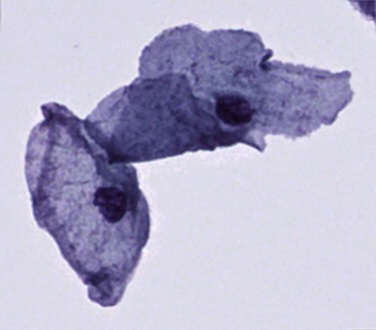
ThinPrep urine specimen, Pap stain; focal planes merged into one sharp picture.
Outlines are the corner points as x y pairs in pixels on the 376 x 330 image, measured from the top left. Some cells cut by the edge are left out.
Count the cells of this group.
Cells identified: 3 superficial squamous cells.
Superficial squamous epithelial cell at [102 143 111 156 135 163 194 151 212 151 230 145 247 145 263 151 268 135 296 139 310 134 320 126 330 124 352 101 352 80 349 73 333 73 316 67 277 61 264 46 262 39 252 31 216 29 205 33 192 24 179 25 161 32 142 52 138 61 138 77 126 89 125 111 116 119]
Superficial squamous epithelial cell at [82 128 102 156 112 162 127 165 252 144 244 137 223 129 218 123 209 98 187 73 178 72 164 73 129 83 96 107]
Superficial squamous epithelial cell at [46 103 42 107 44 121 31 130 26 148 26 183 32 195 34 219 51 234 62 257 86 283 88 297 102 307 114 307 122 299 134 277 144 245 150 237 150 208 140 191 134 166 124 161 111 148 93 124 80 119 58 103]